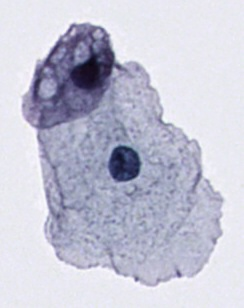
Papanicolaou-stained urine cytology from a healthy person.
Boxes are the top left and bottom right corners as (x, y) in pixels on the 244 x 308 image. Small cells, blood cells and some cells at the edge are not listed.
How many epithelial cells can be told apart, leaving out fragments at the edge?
In this view: 2 superficial squamous cells.
Superficial squamous cells: (22, 23), (116, 128); (38, 49), (223, 288)